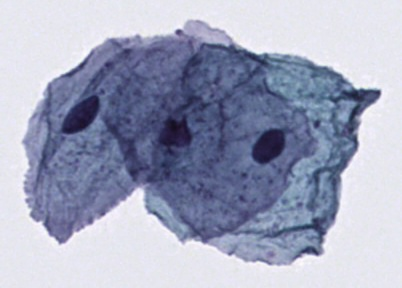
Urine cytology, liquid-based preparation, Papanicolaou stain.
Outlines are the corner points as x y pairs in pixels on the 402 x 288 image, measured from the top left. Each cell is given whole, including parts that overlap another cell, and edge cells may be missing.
- [189 20 176 36 156 49 114 87 102 112 100 127 108 140 126 158 137 186 146 194 154 196 180 225 204 243 238 231 261 217 290 190 289 172 297 162 307 161 314 156 319 140 305 114 287 100 268 93 258 59 243 43 208 25]: superficial squamous epithelial cell
- [187 35 191 42 191 53 180 68 177 78 169 87 154 88 152 91 159 104 159 125 155 140 153 172 145 184 146 207 179 240 205 242 224 254 248 262 288 266 302 256 321 255 325 250 325 237 339 212 345 168 359 147 362 112 379 99 381 92 376 88 357 90 339 73 327 66 315 65 302 56 257 56 230 42 199 42]: superficial squamous epithelial cell
- [179 35 111 38 94 49 77 68 57 77 46 88 43 100 37 104 23 140 29 159 29 170 23 190 31 217 41 222 57 241 67 242 77 231 116 207 137 186 148 183 156 173 161 155 163 130 185 89 183 69 191 47]: superficial squamous epithelial cell
In this view: 3 superficial squamous cells.